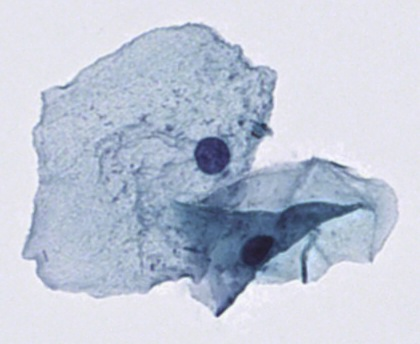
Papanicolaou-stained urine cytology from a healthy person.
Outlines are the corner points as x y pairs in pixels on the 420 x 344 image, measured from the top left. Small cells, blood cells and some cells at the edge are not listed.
- [276 72 268 66 253 64 246 58 243 49 232 42 226 42 204 24 183 24 150 30 84 69 68 85 47 89 42 96 41 119 32 136 38 156 40 186 34 198 32 228 22 250 26 259 36 263 40 280 54 290 83 292 96 298 143 294 170 280 186 278 194 282 202 281 209 269 213 252 230 236 234 216 246 199 258 144 272 134 268 121 274 107]: superficial squamous epithelial cell
- [392 188 381 180 366 178 338 162 310 158 302 162 279 162 225 182 203 200 180 204 174 209 172 220 183 247 186 273 192 280 191 294 206 304 213 315 220 316 254 280 264 284 278 284 289 280 312 282 319 279 336 262 372 262 398 218 398 206]: superficial squamous epithelial cell
Cells identified: 2 superficial squamous cells.